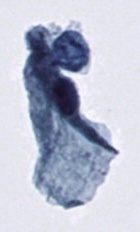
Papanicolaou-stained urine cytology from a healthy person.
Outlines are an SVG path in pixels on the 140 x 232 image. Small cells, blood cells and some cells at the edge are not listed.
- d="M72 19L53 33L46 45V54L62 71L85 76L92 64V49L81 33L79 22Z": urothelial cell
- d="M32 26L26 33V44L30 51L22 72L30 99L32 124L40 148L32 182L50 204L63 208H78L94 198L108 173V166L118 151L112 144L110 130L83 116L78 90L69 77L63 75L52 52L50 28Z": superficial squamous cell
1 superficial squamous cell and 1 urothelial cell.